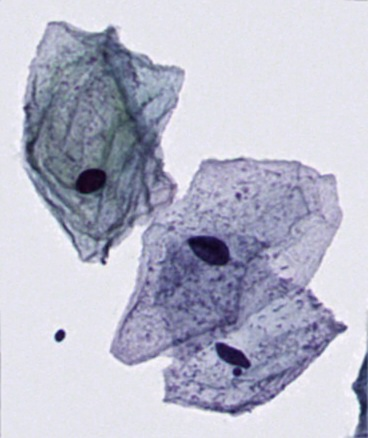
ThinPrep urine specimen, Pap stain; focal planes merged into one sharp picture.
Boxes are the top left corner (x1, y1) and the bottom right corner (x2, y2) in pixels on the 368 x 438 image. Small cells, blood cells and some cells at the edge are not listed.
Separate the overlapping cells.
Cells identified: 3 superficial squamous cells.
- x1=22, y1=21, x2=184, y2=263: superficial squamous epithelial cell
- x1=110, y1=157, x2=342, y2=365: superficial squamous epithelial cell
- x1=164, y1=261, x2=346, y2=415: superficial squamous epithelial cell